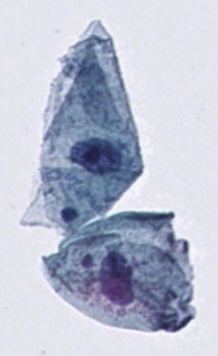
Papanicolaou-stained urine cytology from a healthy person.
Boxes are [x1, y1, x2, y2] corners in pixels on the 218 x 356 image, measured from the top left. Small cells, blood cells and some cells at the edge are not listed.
Superficial squamous epithelial cell at [21, 20, 143, 236]
Superficial squamous epithelial cell at [43, 212, 197, 332]
In this view: 2 superficial squamous cells.